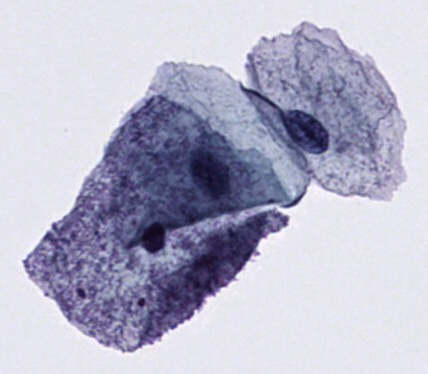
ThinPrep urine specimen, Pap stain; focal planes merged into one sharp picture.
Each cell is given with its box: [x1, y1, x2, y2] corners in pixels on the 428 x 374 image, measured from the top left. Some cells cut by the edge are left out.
Superficial squamous cell at [244, 23, 406, 201]
Superficial squamous cell at [102, 61, 312, 225]
Superficial squamous cell at [23, 96, 293, 354]
3 superficial squamous cells.